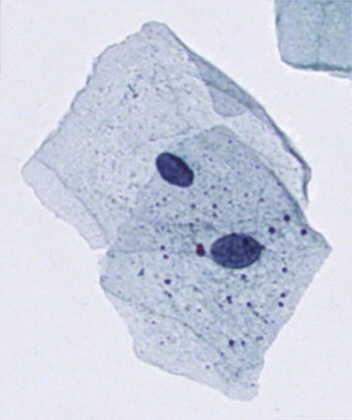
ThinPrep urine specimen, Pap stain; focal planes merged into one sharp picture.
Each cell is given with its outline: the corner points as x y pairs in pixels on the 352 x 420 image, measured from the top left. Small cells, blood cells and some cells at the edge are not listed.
- [23 166 22 178 31 185 43 205 73 225 92 248 98 250 164 250 183 258 204 256 226 268 238 269 256 255 277 253 288 236 300 232 306 225 304 204 310 169 302 154 248 92 231 81 224 72 186 48 166 24 148 22 143 29 99 55 92 66 86 86 75 96 68 114]: superficial squamous cell
- [221 126 178 138 163 148 158 156 156 177 138 193 131 218 102 256 100 285 128 326 132 348 139 360 170 374 206 384 234 400 250 402 258 395 258 378 264 366 264 354 289 321 304 290 312 282 322 262 329 257 332 247 324 236 307 223 303 202 283 176 266 162 258 147 240 138 229 128]: superficial squamous cell
2 superficial squamous cells.